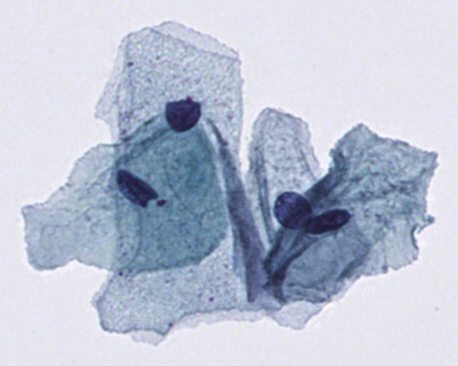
Urine cytology, liquid-based preparation, Papanicolaou stain.
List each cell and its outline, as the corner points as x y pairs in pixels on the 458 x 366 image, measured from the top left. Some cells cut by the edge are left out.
1. Superficial squamous epithelial cell: [167 21 155 27 133 31 124 38 95 114 111 127 115 137 111 152 113 187 118 196 134 205 152 209 172 219 184 219 210 204 221 189 219 172 224 166 237 161 243 127 241 59 235 51 213 37]
2. Superficial squamous epithelial cell: [204 127 197 123 177 125 159 119 119 138 115 145 98 145 88 150 75 163 64 186 45 203 23 207 25 247 29 263 39 271 61 267 74 259 79 263 109 269 115 273 152 273 194 265 220 248 229 236 229 204 223 188 217 152]
3. Superficial squamous epithelial cell: [437 153 415 149 397 139 385 139 375 135 365 125 355 125 332 149 329 170 301 195 283 195 275 200 273 210 279 229 267 251 261 286 279 307 275 317 278 324 296 329 301 324 302 310 319 309 336 301 360 277 407 267 417 259 419 247 415 233 433 222 427 211 427 189 437 169]
4. Superficial squamous epithelial cell: [263 109 250 133 240 177 229 191 231 261 234 264 236 280 252 290 268 293 274 299 270 313 283 327 297 333 315 322 328 308 330 300 367 270 372 260 374 245 349 213 345 197 323 170 312 147 307 124 294 115]
4 superficial squamous cells.